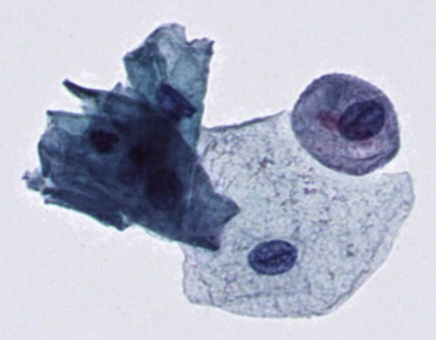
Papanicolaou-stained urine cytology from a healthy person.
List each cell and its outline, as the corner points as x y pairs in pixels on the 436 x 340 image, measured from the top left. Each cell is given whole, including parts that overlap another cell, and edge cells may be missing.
1. Superficial squamous epithelial cell: [168 22 150 31 131 46 122 58 121 67 137 93 146 128 161 154 179 166 206 167 214 161 209 163 199 147 216 44 210 34 201 38 188 38 185 36 181 23]
2. Superficial squamous epithelial cell: [320 76 304 90 290 116 292 130 302 146 325 166 348 174 371 174 392 161 400 148 400 128 396 112 387 96 373 84 349 74 333 72]
3. Superficial squamous epithelial cell: [48 112 48 125 38 143 38 155 44 176 59 194 56 200 59 205 86 212 105 224 118 228 136 224 164 240 176 240 189 246 214 248 219 242 226 224 236 214 236 203 214 188 201 168 191 144 165 117 148 106 128 108 118 104 99 114 62 110]
4. Superficial squamous epithelial cell: [204 129 196 141 194 164 186 175 186 195 176 216 176 237 186 246 182 289 184 296 192 303 222 308 238 316 315 318 329 314 343 305 381 267 392 250 392 244 402 224 414 208 414 182 410 175 404 172 374 175 372 171 349 160 337 140 324 137 311 142 303 137 290 114 273 114 232 126]
In this view: 4 superficial squamous cells.